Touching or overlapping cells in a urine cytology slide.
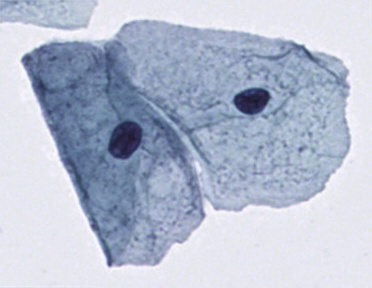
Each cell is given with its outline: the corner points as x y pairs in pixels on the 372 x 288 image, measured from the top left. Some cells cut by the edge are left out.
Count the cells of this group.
Cells identified: 2 superficial squamous cells.
- [110 39 109 103 124 138 137 152 161 156 171 162 185 182 215 210 238 213 246 206 279 209 310 198 325 187 350 149 351 135 345 112 350 94 349 70 335 55 309 51 305 46 290 41 251 34 188 29 170 22 130 22]: superficial squamous epithelial cell
- [28 52 22 58 22 66 29 76 34 94 40 102 42 116 56 141 60 159 69 172 80 204 104 250 104 256 112 266 160 264 169 247 176 242 185 241 206 216 204 196 191 151 180 134 136 88 129 57 118 41 59 40]: superficial squamous epithelial cell